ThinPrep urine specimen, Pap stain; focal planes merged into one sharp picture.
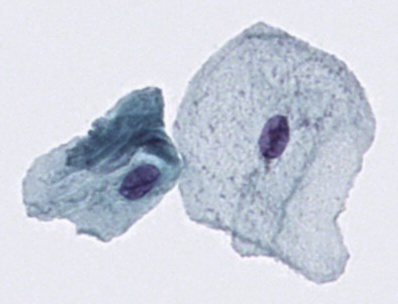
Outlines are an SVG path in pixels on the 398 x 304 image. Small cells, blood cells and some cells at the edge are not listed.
1. Superficial squamous epithelial cell: d="M161 90L157 86H149L129 93L116 103L109 114L100 117L87 135L62 144L37 158L23 180V203L28 214L37 220L67 218L75 224L78 232L102 242H109L153 210L177 184L181 171L177 151L163 130L165 101Z"
2. Superficial squamous epithelial cell: d="M255 22L217 50L191 78L171 128L181 158L179 192L189 218L207 228L229 232L231 246L238 255L271 257L287 264L308 280L317 284H330L342 275L347 266V247L337 220L361 170L363 155L375 138V117L362 86L339 58L317 50L265 22Z"
2 superficial squamous cells.